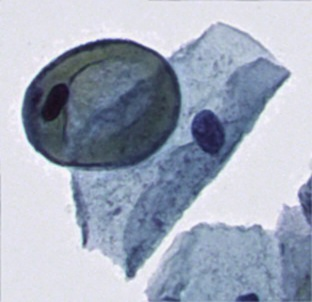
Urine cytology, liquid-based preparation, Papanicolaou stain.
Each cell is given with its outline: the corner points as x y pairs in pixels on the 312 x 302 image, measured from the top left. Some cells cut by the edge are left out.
- [169 62 150 48 130 39 99 39 66 51 46 65 26 90 22 101 22 122 30 145 48 161 66 167 123 169 148 159 171 137 182 114 182 87]: superficial squamous epithelial cell
- [231 25 216 23 204 35 179 48 170 61 164 61 115 110 101 119 68 164 72 170 70 185 83 245 102 252 119 264 127 277 135 276 170 233 182 213 219 174 242 139 249 134 267 102 290 77 290 71 278 64 257 40]: superficial squamous epithelial cell
2 superficial squamous cells.